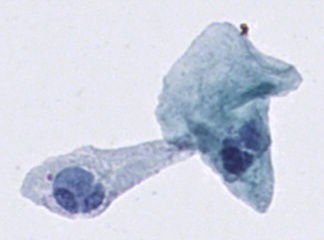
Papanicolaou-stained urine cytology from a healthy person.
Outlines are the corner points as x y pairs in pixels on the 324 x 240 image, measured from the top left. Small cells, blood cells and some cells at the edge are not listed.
- [215 22 193 41 186 54 167 73 156 108 157 120 168 142 187 151 198 152 207 167 222 178 234 196 256 211 266 212 274 195 268 104 272 98 296 90 302 83 302 76 292 65 259 53 246 38 243 28 228 22]: superficial squamous cell
- [198 144 195 137 185 134 178 138 154 140 120 150 99 150 83 146 74 152 49 158 28 173 20 190 24 197 34 200 58 216 98 218 120 194 132 186 140 184 165 167 196 154]: superficial squamous cell
Cells identified: 2 superficial squamous cells.